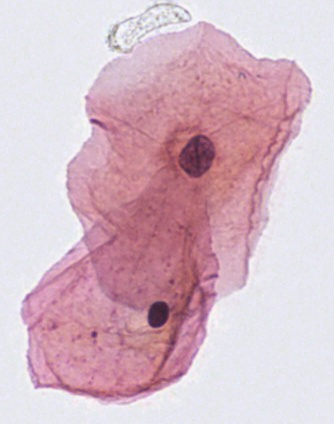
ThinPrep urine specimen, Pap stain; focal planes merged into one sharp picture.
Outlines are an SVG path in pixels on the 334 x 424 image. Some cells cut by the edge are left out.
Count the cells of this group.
2 superficial squamous cells.
- d="M209 22H199L183 32L155 34L140 42L127 56L111 60L100 71L85 99V110L93 132L66 168L67 198L85 230V241L91 251L97 279L107 295L131 308L147 310L164 305L181 310L197 293L213 292L218 296L233 294L247 284L249 260L269 221V197L277 179L279 159L299 133L301 116L312 95L313 88L309 78L295 62L252 56L232 37Z": superficial squamous epithelial cell
- d="M196 179L180 172H165L158 176L140 196L120 209L109 224L87 231L82 241L55 262L25 297L20 312L29 336L27 370L36 388L63 390L104 404H131L174 385L189 372L205 342L211 308L221 294L217 257L211 244L209 214Z": superficial squamous epithelial cell